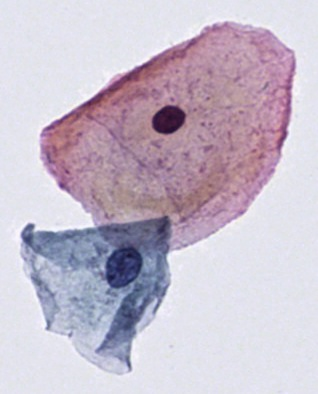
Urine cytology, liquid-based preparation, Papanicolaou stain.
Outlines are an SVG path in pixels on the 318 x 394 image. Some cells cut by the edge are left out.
Superficial squamous cell at d="M271 31L231 21L211 24L197 37L173 45L144 64L115 76L93 99L81 103L77 109L43 129L39 139L43 167L63 191L81 203L102 232L119 245H131L153 253H164L169 249L189 247L215 233L247 211L259 191L273 177L275 167L281 159V149L286 141L293 107V79L297 59L290 48Z"
Superficial squamous cell at d="M27 225L23 230L21 255L25 271L35 285L43 307L47 329L53 333L67 335L78 352L94 365L109 373L129 375L133 369L131 345L154 317L171 285V273L167 264V253L171 249V228L168 223L161 219H144L131 223H109L98 227L62 231H40L33 225Z"
In this view: 2 superficial squamous cells.